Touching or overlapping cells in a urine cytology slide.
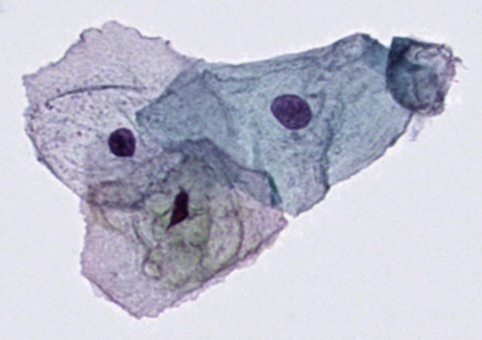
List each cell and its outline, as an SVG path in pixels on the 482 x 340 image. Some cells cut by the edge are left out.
- d="M24 70L23 78L28 91L24 112L26 140L34 148L39 166L52 172L73 195L90 207H108L119 212L142 211L151 195L161 192L184 193L201 184L227 193L233 189L245 168V144L236 132L224 100L210 75L194 59L178 55L167 40L146 36L123 20L109 21L98 29L85 30L77 44L55 62L40 69Z": superficial squamous epithelial cell
- d="M437 77L427 66L401 57L367 36H358L259 64L212 62L190 67L154 102L140 110L136 119L143 135L154 140L162 150L168 153H181L200 182L247 194L255 201L281 213L299 217L321 205L332 187L375 165L399 143L417 111L436 91Z": superficial squamous epithelial cell
- d="M265 170L237 162L219 146L202 138L155 144L138 149L124 161L118 173L95 183L81 200L79 209L85 220L80 260L82 275L99 296L121 306L136 318H155L173 306L191 302L205 288L218 284L233 270L247 268L255 263L285 229L287 217L283 212L279 190Z": superficial squamous epithelial cell
In this view: 3 superficial squamous cells.